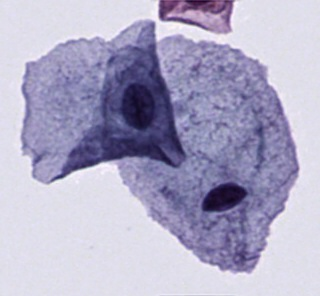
Papanicolaou-stained urine cytology from a healthy person.
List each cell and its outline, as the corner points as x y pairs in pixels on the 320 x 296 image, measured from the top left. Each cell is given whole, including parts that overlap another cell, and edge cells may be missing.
- [152 21 139 20 111 41 84 38 64 42 49 51 45 57 29 62 22 80 26 113 20 146 31 159 32 175 37 181 50 184 75 170 130 156 148 156 172 166 181 163 184 152 174 128 168 87 154 52 156 28]: superficial squamous cell
- [166 36 155 47 152 54 152 73 148 77 143 78 131 72 122 76 123 99 120 120 116 124 102 127 98 137 112 156 119 160 121 178 160 226 174 234 202 261 225 272 252 272 268 242 272 221 286 206 300 170 288 120 284 116 280 98 268 82 268 71 264 64 232 46 194 42 179 34]: superficial squamous cell
2 superficial squamous cells.